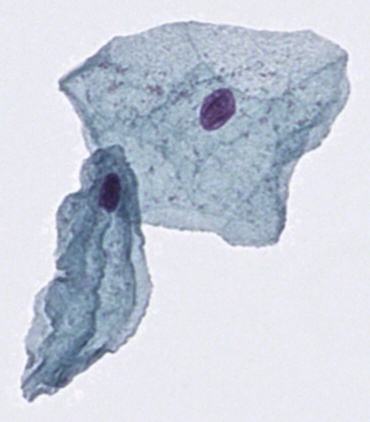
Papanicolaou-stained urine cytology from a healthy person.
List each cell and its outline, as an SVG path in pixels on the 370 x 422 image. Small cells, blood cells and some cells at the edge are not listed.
Superficial squamous cell at d="M59 79V89L81 117L83 141L91 151L85 165L83 183L103 207L149 225L185 231H211L236 247H271L278 242L287 219L289 181L293 167L303 153L318 147L327 137L351 91L347 79V53L315 32L252 31L234 25L193 21L168 23L153 27L145 33L117 37Z"
Superficial squamous cell at d="M115 145L88 156L79 175L81 189L68 194L57 209V273L35 295L33 319L25 339L27 365L21 378V391L26 398L37 399L57 393L89 365L124 346L136 331L149 305L153 283L145 257V235L141 228L137 199L139 185L136 175L125 159V153Z"
In this view: 2 superficial squamous cells.